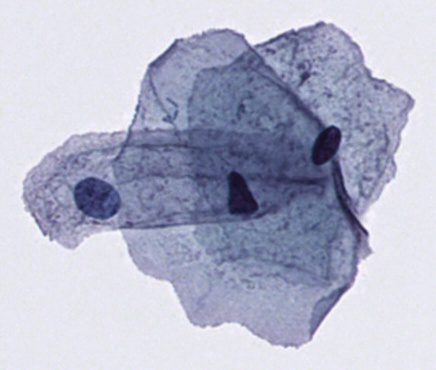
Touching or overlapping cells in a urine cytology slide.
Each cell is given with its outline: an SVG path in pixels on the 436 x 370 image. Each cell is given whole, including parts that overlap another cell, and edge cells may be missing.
Superficial squamous cell at d="M413 99L406 91L374 77L364 63L362 49L358 43L336 25L320 21L284 32L274 39L257 44L253 49H247L228 65L198 74L188 99V125L177 143L185 152L195 174L202 177H218L225 182L228 188V202L219 217L221 221H256L321 199L333 202L350 221H357L374 205L396 173L394 153L400 145V133L413 109Z"
Superficial squamous cell at d="M19 197L37 227L56 245L72 250L89 245L101 234L141 231L165 222L188 225L234 222L299 209L325 198L329 181L300 140L283 130L175 129L159 133H132L106 129L69 137L52 146L29 173Z"
Superficial squamous cell at d="M218 28L172 44L143 72L134 98L129 132L123 150L116 157L111 169L115 210L132 260L145 274L162 279L174 288L182 310L192 326L210 328L217 324L237 323L279 347L294 348L316 337L327 316L349 291L360 272V258L370 234L343 190L339 179L335 143L300 104L279 73L238 30Z"
3 superficial squamous cells.